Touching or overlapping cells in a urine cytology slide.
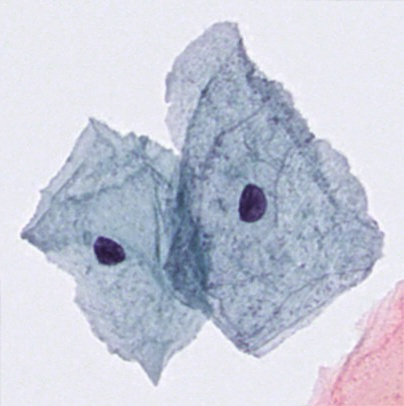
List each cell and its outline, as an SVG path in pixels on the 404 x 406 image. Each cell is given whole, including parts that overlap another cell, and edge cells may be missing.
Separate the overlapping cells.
In this view: 2 superficial squamous cells.
1. Superficial squamous cell: d="M225 21L213 25L178 58L166 79L170 113L180 124L178 145L181 156L176 191L164 213V230L168 243L164 271L177 297L213 320L214 325L238 351L252 357H264L286 338L313 322L338 295L356 287L367 278L382 255L384 235L380 225L369 215L362 183L351 173L344 155L328 142L312 136L295 109L289 92L265 76L251 62L243 49L238 27Z"
2. Superficial squamous cell: d="M92 119L79 137L64 167L42 189L34 217L23 228L22 237L54 264L76 277V304L87 317L94 334L104 342L108 351L120 359L136 362L151 382L158 383L173 354L182 351L192 342L210 315L212 249L196 213L194 177L177 155L148 136L135 133L120 135L106 124Z"